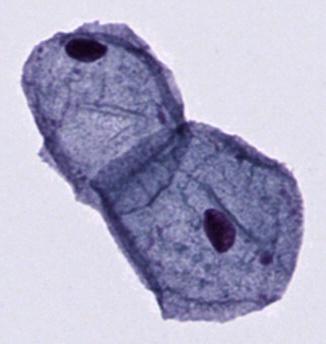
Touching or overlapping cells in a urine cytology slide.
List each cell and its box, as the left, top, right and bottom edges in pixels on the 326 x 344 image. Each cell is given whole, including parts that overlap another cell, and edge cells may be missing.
Superficial squamous epithelial cell at left=21, top=22, right=191, bottom=212
Superficial squamous epithelial cell at left=91, top=122, right=305, bottom=322
2 superficial squamous cells.